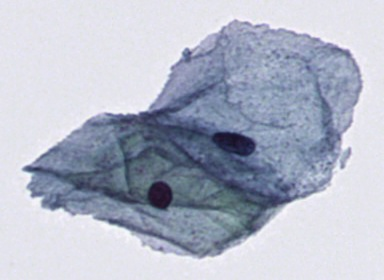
ThinPrep urine specimen, Pap stain; focal planes merged into one sharp picture.
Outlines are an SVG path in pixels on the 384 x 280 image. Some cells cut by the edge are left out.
- d="M230 20L202 39L192 50L184 52L182 60L171 72L159 103L150 111L141 114L142 126L162 135L173 148L192 158L212 177L229 186L275 203H300L310 199L330 185L334 178L343 148V133L349 126L360 96L359 66L350 51L314 37L295 34L286 29H270L268 24L250 25Z": superficial squamous cell
- d="M27 169L30 172L28 191L32 196L40 198L44 208L93 216L112 226L126 228L156 252L190 258H213L232 249L266 226L285 204L258 174L237 162L204 128L174 122L164 115L151 112L94 116L41 155Z": superficial squamous cell
2 superficial squamous cells.